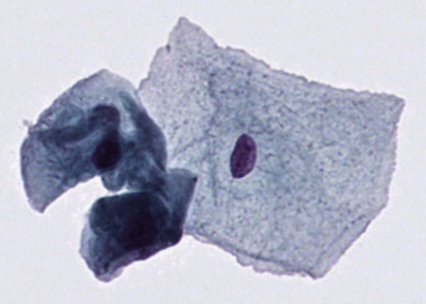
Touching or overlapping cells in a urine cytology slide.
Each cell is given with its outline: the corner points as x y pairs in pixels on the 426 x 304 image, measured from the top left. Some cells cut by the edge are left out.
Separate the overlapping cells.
Cells identified: 3 superficial squamous cells.
Superficial squamous cell at [181 19 175 24 164 47 156 52 149 74 137 91 142 110 137 135 157 171 157 178 149 190 159 193 181 218 186 234 205 244 219 246 233 255 239 264 263 274 323 278 387 206 389 182 397 157 397 125 404 101 391 94 334 88 290 72 273 70 265 62 239 48 223 48 217 45 189 18]
Superficial squamous cell at [129 81 111 70 99 70 71 86 31 126 21 146 21 174 25 194 33 210 43 212 67 189 97 176 112 192 131 190 150 194 161 188 167 170 164 135 139 102]
Superficial squamous cell at [191 175 177 170 165 170 153 190 135 190 118 196 99 198 91 206 85 219 79 250 96 279 101 282 113 282 131 263 153 256 180 241 183 236 183 220 193 196 195 181]